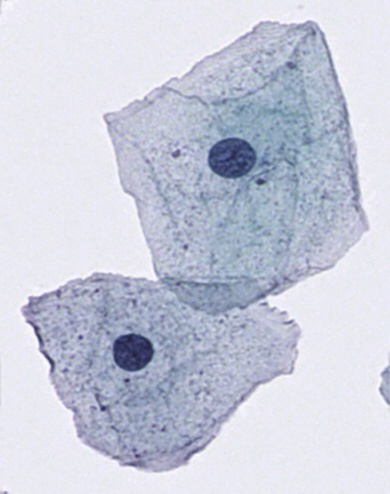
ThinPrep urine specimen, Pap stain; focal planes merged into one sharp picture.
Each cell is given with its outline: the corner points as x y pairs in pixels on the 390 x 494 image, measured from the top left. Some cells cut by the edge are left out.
Superficial squamous epithelial cell at [317 23 262 21 229 47 200 61 183 78 168 81 150 92 146 98 131 102 119 111 105 114 105 124 117 157 119 181 123 191 132 197 137 206 157 277 178 298 201 313 222 315 227 311 241 309 267 295 284 291 311 275 321 273 339 261 369 228 369 221 361 205 357 153 349 127 347 107 327 42]
Superficial squamous epithelial cell at [23 307 24 317 37 334 39 349 51 365 49 379 61 403 73 411 79 438 121 466 151 473 164 473 183 467 217 437 225 423 256 388 271 379 293 372 297 361 297 344 301 337 301 328 295 319 267 303 259 285 246 279 202 281 191 277 175 277 149 281 114 273 93 273 84 279 70 281 45 295 31 297]
Cells identified: 2 superficial squamous cells.